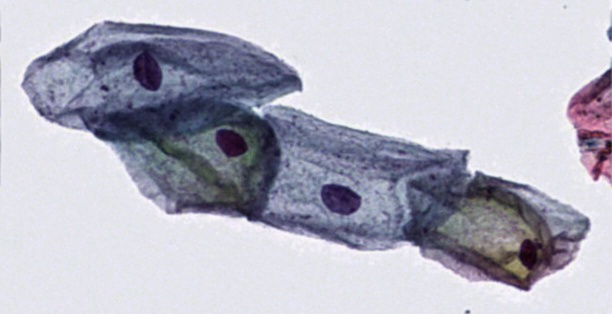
Urine cytology, liquid-based preparation, Papanicolaou stain.
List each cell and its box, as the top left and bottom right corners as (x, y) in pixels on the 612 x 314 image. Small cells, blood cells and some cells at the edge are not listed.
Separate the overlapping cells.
In this view: 4 superficial squamous cells.
1. Superficial squamous cell: (22, 21), (302, 143)
2. Superficial squamous cell: (110, 90), (284, 221)
3. Superficial squamous cell: (240, 105), (470, 251)
4. Superficial squamous cell: (404, 173), (590, 291)